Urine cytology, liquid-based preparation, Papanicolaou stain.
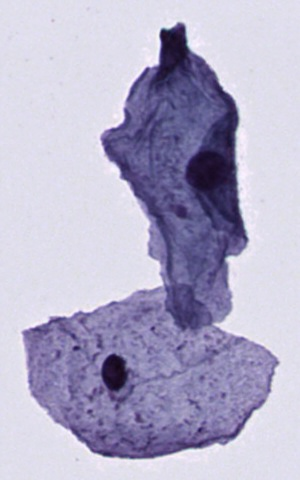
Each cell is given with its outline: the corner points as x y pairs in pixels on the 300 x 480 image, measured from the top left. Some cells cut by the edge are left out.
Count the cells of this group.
Cells identified: 2 superficial squamous cells.
Superficial squamous cell at [166 42 161 48 158 64 144 70 130 89 124 104 124 124 104 130 100 142 105 154 119 168 152 223 148 252 162 266 162 278 168 290 171 311 183 327 196 330 221 322 230 314 232 295 228 286 226 257 239 254 248 244 238 200 236 130 240 118 234 100 225 93 214 70 201 57 191 52 185 43]
Superficial squamous cell at [278 358 257 343 226 333 213 325 205 305 186 286 138 290 122 302 107 304 88 314 50 318 42 325 24 331 28 388 31 394 44 406 54 422 67 427 93 452 108 458 161 458 182 450 196 450 212 444 229 443 238 436 250 416 268 400 279 364]